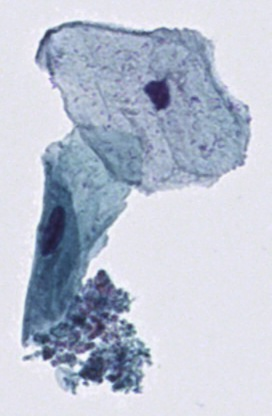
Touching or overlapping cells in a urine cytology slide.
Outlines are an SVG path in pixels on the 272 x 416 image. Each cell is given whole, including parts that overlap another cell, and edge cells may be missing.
- d="M38 46L36 60L60 90L64 108L76 124L79 136L114 179L134 187L142 194H155L186 186L206 188L231 170L240 168L245 162L250 140V112L244 103L231 95L214 69V45L200 32L190 28L134 30L106 22H68L50 28Z": superficial squamous epithelial cell
- d="M132 131L115 126L80 124L64 139L51 143L43 152L42 218L36 231V248L24 309V346L37 345L49 329L68 315L76 302L78 288L91 258L104 247L108 239L110 224L123 212L131 190L139 188L146 168V144Z": superficial squamous epithelial cell
Cells identified: 2 superficial squamous cells.